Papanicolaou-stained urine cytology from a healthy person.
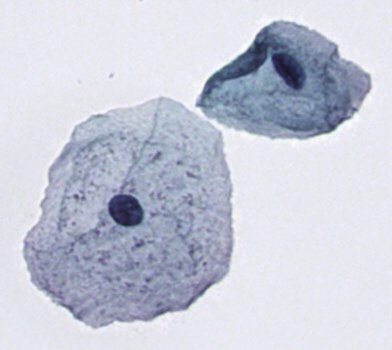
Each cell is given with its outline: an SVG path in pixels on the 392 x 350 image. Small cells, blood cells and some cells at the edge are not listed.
- d="M198 98V109L208 119L224 127L273 139H311L332 132L356 115L372 86V79L364 69L342 59L335 43L323 35L297 23L275 21L257 34L247 51L236 61L210 77Z": superficial squamous epithelial cell
- d="M168 97H159L134 107L114 109L81 122L72 131L70 141L48 171V185L42 197L41 217L28 231L22 251L35 286L55 304L68 309L78 320L95 329L116 321H150L165 313L188 308L206 289L226 277L230 269V256L234 247L232 181L224 157L222 133L178 101Z": superficial squamous epithelial cell
2 superficial squamous cells.